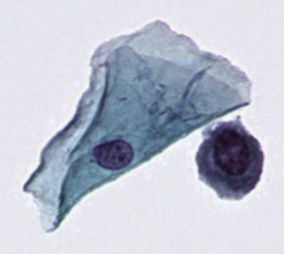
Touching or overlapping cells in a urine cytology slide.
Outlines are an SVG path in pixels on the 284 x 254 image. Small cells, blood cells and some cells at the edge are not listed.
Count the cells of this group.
In this view: 1 superficial squamous cell and 1 urothelial cell.
1. Superficial squamous cell: d="M247 77L239 68L219 55L202 51L190 38L172 31L163 21L151 22L132 35L112 38L100 45L90 58V85L80 99L74 119L45 144L40 154V165L24 184L25 193L38 205L42 231L52 233L71 208L96 187L128 173L210 121L248 104L252 89Z"
2. Urothelial cell: d="M224 121L214 124L206 131L204 141L197 151L196 168L200 179L211 186L219 197L228 201H240L260 181L264 169V150L258 139L241 122Z"